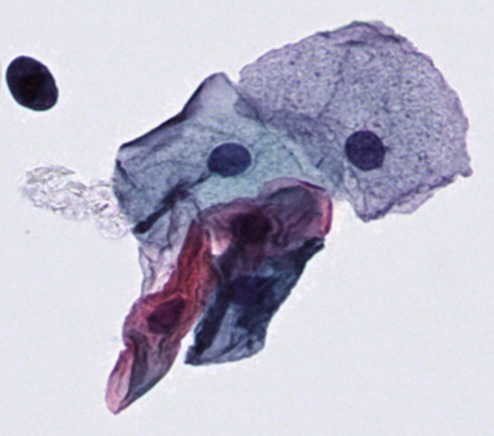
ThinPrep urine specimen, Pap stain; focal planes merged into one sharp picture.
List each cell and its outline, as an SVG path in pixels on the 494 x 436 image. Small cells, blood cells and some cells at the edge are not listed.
Urothelial cell at d="M12 60L5 72V81L15 101L24 108L36 112L52 109L59 98V91L48 68L30 56H19Z"
Superficial squamous cell at d="M246 65L237 79V94L242 111L290 141L297 148L303 161L305 176L331 195L349 202L361 220L375 222L387 214H409L428 201L435 191L448 186L457 178H468L473 174L467 151L469 122L459 96L427 54L418 51L413 42L383 22H351L335 30L317 32L305 40L269 50Z"
Superficial squamous cell at d="M345 158L333 136L315 118L295 110L269 108L234 85L227 75L215 72L197 88L181 113L118 149L111 185L120 213L130 224L139 242L174 248L181 236L192 226L211 233L232 221L247 223L259 216L265 208L286 198L304 196L333 202L343 193Z"
Superficial squamous cell at d="M325 188L296 178H279L269 182L258 198H239L204 212L198 218V224L207 231L209 240L219 250L204 263L200 289L203 314L196 324L185 354L186 363L194 366L225 364L250 358L262 350L274 314L300 278L307 260L321 250L323 240L333 226V199Z"
Superficial squamous cell at d="M195 202L181 203L159 220L138 256L142 289L124 316L126 348L114 361L106 382V405L114 417L147 393L160 379L187 331L208 308L218 287L219 256L214 234L203 208Z"
4 superficial squamous cells and 1 urothelial cell.